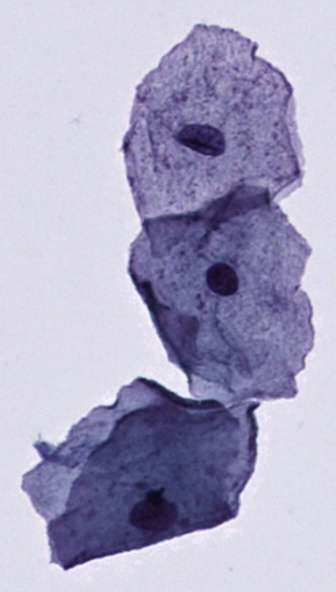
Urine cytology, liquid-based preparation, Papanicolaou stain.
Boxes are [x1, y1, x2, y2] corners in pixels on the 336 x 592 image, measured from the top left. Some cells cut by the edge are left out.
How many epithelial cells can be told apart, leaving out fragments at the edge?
Cells identified: 3 superficial squamous cells.
Superficial squamous cells: [122, 24, 304, 252]; [128, 182, 314, 402]; [20, 378, 258, 568]